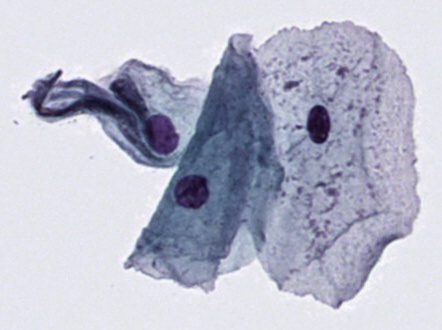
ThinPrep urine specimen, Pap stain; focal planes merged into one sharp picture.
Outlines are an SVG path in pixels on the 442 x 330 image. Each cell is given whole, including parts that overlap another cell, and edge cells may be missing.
- d="M92 77L86 87L89 110L109 140L136 164L154 171L177 169L186 164L206 144L203 145L219 108L215 86L208 80L191 77L140 58L131 59L114 71Z": superficial squamous cell
- d="M349 21H329L310 30L287 27L253 51H233L234 55L225 59L215 71L209 101L182 165L184 169L194 168L196 155L201 149L216 147L227 164L225 195L229 201L243 207L253 230L257 258L266 273L283 292L313 297L335 309L356 296L379 261L383 249L411 233L421 209L417 193V149L413 135L415 91L398 54L386 46L375 31Z": superficial squamous cell
- d="M252 59H230L218 66L197 133L177 173L169 181L155 213L125 261L127 269L141 271L153 279H169L182 287L211 293L219 275L249 265L261 253L271 217L279 201L285 171L273 138V114L259 87L257 68Z": superficial squamous cell
Cells identified: 3 superficial squamous cells.